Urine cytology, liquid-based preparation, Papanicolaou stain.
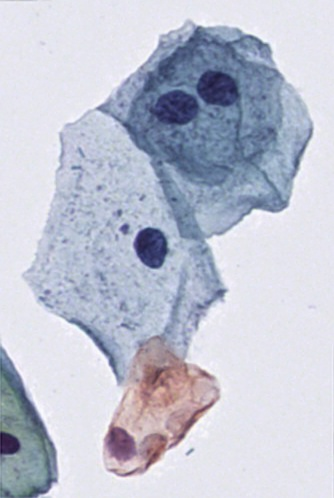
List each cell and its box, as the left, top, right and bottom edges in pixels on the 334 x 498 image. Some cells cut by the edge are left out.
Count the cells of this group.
Cells identified: 3 superficial squamous cells.
1. Superficial squamous epithelial cell: left=99, top=23, right=313, bottom=237
2. Superficial squamous epithelial cell: left=23, top=107, right=227, bottom=387
3. Superficial squamous epithelial cell: left=102, top=335, right=221, bottom=477